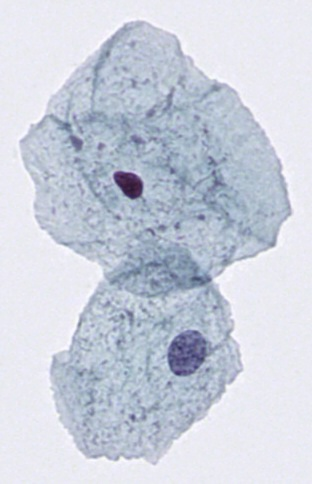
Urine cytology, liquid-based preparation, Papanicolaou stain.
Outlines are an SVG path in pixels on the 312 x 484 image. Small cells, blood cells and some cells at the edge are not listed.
1. Superficial squamous epithelial cell: d="M137 21L129 22L114 32L50 98L46 115L28 130L20 142L24 165L36 186L34 216L41 227L63 246L98 262L106 273V279L117 287L143 298H165L197 290L236 260L251 258L274 247L278 241L279 228L292 213V204L288 198L280 160L270 140L233 89L205 77L196 64L184 56L177 37Z"
2. Superficial squamous epithelial cell: d="M176 241L145 236L132 244L127 253L107 270L81 311L70 348L58 352L52 359L50 379L58 416L73 436L78 449L90 458L144 460L151 464L160 462L175 439L192 424L203 419L208 410L224 396L229 383L242 370L240 350L232 335L234 320L230 304L187 248Z"
2 superficial squamous cells.